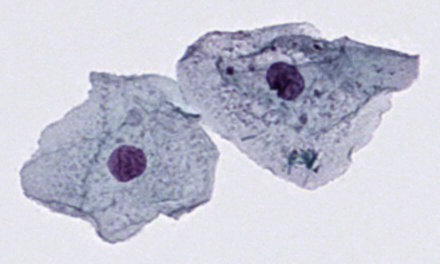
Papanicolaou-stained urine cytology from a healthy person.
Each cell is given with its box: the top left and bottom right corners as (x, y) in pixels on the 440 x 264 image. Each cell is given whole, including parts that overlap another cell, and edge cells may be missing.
Superficial squamous cell at (176, 22), (420, 190)
Superficial squamous cell at (20, 72), (218, 244)
2 superficial squamous cells.